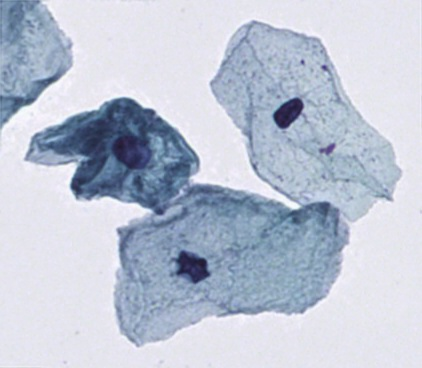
Touching or overlapping cells in a urine cytology slide.
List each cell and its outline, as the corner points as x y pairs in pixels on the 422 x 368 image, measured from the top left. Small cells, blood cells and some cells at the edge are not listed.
Superficial squamous cell at [243 24 230 38 223 64 211 81 211 92 244 135 255 174 294 203 301 206 327 206 351 222 362 217 376 200 392 197 401 171 391 144 358 115 346 96 322 41 314 36 267 26 263 22]
Superficial squamous cell at [134 115 130 109 103 106 44 127 29 139 24 161 32 168 87 162 125 143 134 130]
Superficial squamous cell at [109 100 100 107 79 134 81 162 71 181 71 192 75 198 81 200 111 197 123 202 135 202 151 210 167 208 186 182 198 172 200 160 176 129 152 110 139 106 129 98]
Superficial squamous cell at [119 228 119 268 113 302 119 330 124 337 138 346 165 340 205 316 261 312 303 313 323 300 340 276 343 250 351 235 348 223 333 206 314 204 293 209 273 198 253 192 199 182 185 184 179 194 162 208]
In this view: 4 superficial squamous cells.